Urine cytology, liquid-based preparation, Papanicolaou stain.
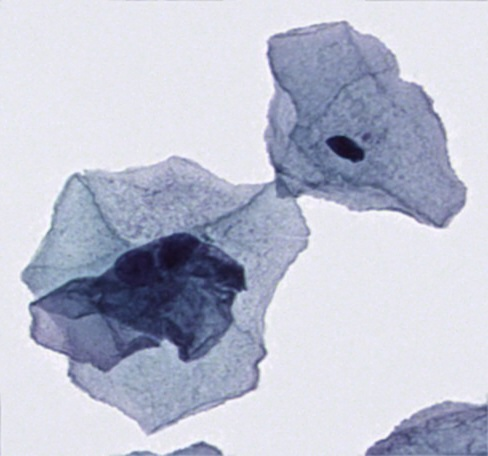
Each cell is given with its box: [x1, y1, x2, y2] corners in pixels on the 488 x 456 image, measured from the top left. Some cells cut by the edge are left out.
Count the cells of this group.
3 superficial squamous cells.
1. Superficial squamous epithelial cell: [264, 22, 468, 228]
2. Superficial squamous epithelial cell: [21, 156, 310, 434]
3. Superficial squamous epithelial cell: [28, 231, 248, 371]